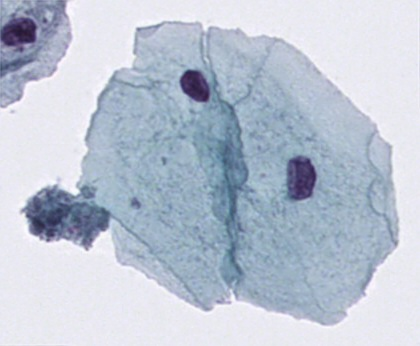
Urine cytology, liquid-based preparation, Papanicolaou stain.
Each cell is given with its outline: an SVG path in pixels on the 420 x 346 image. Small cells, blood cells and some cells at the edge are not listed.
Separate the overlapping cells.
In this view: 2 superficial squamous cells.
1. Superficial squamous cell: d="M212 27L204 33V70L200 75L202 85L199 87L193 79L188 78L184 81V89L200 105L192 125V140L199 161L210 179L212 231L221 246L216 263L218 277L239 300L268 311L331 327L345 318L349 307L362 299L376 267L394 251L400 241L396 195L392 182V149L379 138L372 119L357 110L314 67L306 55L281 39L266 35H248L239 29Z"
2. Superficial squamous cell: d="M164 21L137 29L134 35V61L131 67L117 70L100 91L88 131L84 135L86 155L82 159L78 187L84 199L100 205L110 216L116 259L120 263L140 269L151 280L184 302L194 305L196 309L210 311L230 300L242 275L240 259L236 254L240 240V195L248 180L242 124L235 107L216 87L208 54V33L203 25L196 21Z"